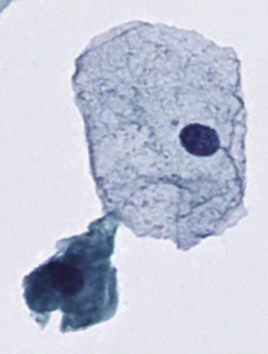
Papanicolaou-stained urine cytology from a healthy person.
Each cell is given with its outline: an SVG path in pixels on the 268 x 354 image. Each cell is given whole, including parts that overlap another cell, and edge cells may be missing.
Superficial squamous cell at d="M122 23L110 31H104L88 43L76 61L72 77L74 100L84 121L92 179L105 210L114 213L136 235L152 239H169L178 249L188 251L202 239L216 237L247 213L243 196L246 185L244 140L248 123L242 97V75L238 54L230 47L214 44L196 31L142 21Z"
Superficial squamous cell at d="M115 211H108L96 219L83 234L59 240L50 259L24 277V299L42 326L46 327L50 315L57 309L62 313V331L67 333L104 323L115 315L120 301L118 275L112 263L114 238L120 225V215Z"
2 superficial squamous cells.